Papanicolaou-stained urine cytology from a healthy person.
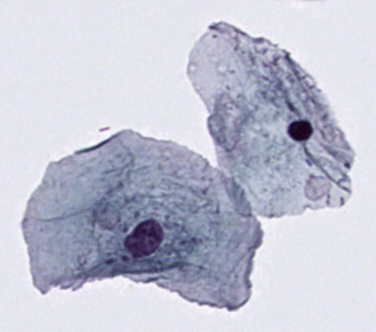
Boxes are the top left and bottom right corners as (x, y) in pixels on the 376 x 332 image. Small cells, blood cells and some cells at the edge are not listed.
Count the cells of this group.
Cells identified: 2 superficial squamous cells.
Superficial squamous cells: (188, 23), (356, 217); (22, 130), (264, 312)